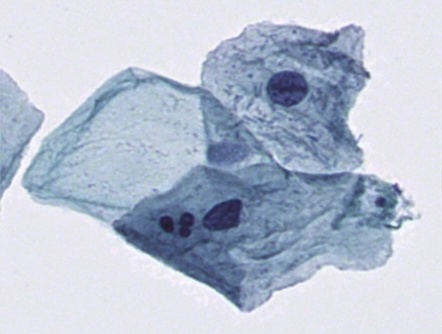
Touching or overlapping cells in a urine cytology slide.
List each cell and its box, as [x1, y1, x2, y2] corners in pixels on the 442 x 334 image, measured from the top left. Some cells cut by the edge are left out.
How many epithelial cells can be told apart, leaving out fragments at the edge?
Cells identified: 2 superficial squamous cells.
- [203, 22, 371, 260]: superficial squamous epithelial cell
- [114, 162, 419, 314]: superficial squamous epithelial cell